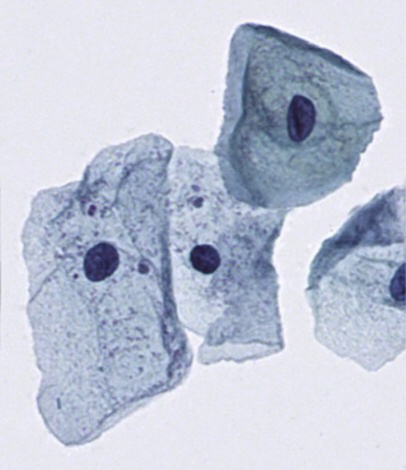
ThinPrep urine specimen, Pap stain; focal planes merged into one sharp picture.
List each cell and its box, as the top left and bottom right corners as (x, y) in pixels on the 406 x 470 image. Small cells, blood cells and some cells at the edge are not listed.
1. Superficial squamous epithelial cell: (215, 23), (383, 209)
2. Superficial squamous epithelial cell: (113, 147), (286, 363)
3. Superficial squamous epithelial cell: (305, 187), (406, 371)
4. Superficial squamous epithelial cell: (21, 133), (193, 446)
In this view: 4 superficial squamous cells.